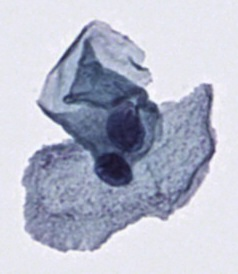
Touching or overlapping cells in a urine cytology slide.
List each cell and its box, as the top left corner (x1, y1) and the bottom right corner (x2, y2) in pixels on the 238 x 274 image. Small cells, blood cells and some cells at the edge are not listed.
Superficial squamous cells: x1=37, y1=21, x2=161, y2=163; x1=21, y1=83, x2=217, y2=251
Cells identified: 2 superficial squamous cells.